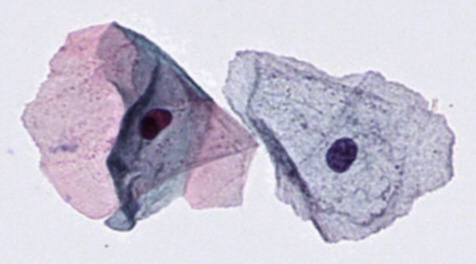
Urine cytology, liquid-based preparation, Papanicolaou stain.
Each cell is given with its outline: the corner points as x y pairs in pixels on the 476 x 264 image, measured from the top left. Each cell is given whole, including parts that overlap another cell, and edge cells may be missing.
- [64 38 60 49 51 58 45 83 22 113 22 124 42 156 40 174 67 206 83 218 102 221 105 227 116 231 133 230 140 219 166 211 181 197 195 211 243 206 243 187 253 154 260 147 259 140 212 101 163 49 118 23 81 29 69 33]: superficial squamous epithelial cell
- [232 58 223 89 224 99 266 148 276 176 276 197 301 218 312 223 322 239 328 242 364 240 386 229 394 220 406 216 419 196 446 186 453 177 454 132 442 114 429 109 424 98 403 84 388 82 379 72 332 76 296 58 254 50 242 50]: superficial squamous epithelial cell
In this view: 2 superficial squamous cells.